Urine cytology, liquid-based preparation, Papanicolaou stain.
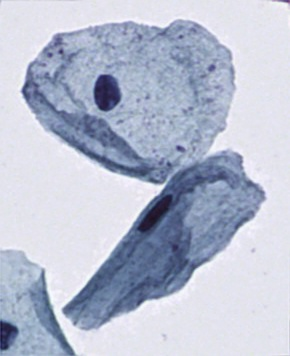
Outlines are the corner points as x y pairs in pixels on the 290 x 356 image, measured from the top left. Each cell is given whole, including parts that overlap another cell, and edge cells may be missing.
- [233 55 203 26 189 20 177 20 167 28 135 22 100 24 75 32 55 34 30 64 22 96 45 130 107 171 151 184 169 184 177 176 196 167 216 137 227 127 227 114 235 92]: superficial squamous epithelial cell
- [242 156 235 151 224 150 179 170 167 182 165 190 145 206 126 236 115 246 102 267 92 275 84 289 67 303 63 309 66 318 83 330 95 330 117 316 133 312 145 301 165 298 179 292 194 269 223 250 235 232 259 212 265 202 265 190 245 176]: superficial squamous epithelial cell
In this view: 2 superficial squamous cells.